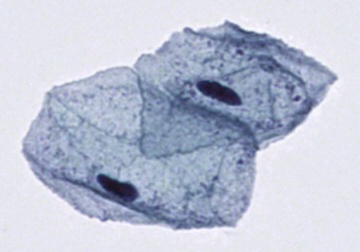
Papanicolaou-stained urine cytology from a healthy person.
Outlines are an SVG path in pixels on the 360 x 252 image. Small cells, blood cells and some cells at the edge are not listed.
Superficial squamous cell at d="M336 75L332 70L280 39L248 32L234 23L226 22L214 28H184L170 36L154 54L140 56L134 64L142 96V148L151 158H169L216 146H244L257 151L258 148L280 140L302 123L310 111L322 102L329 87L336 81Z"
Superficial squamous cell at d="M48 91L41 112L26 134L22 152L34 174L60 198L86 216L106 222L160 224L175 230H191L216 226L230 228L239 222L248 209L254 192L258 145L244 124L212 110L197 94H166L147 85L132 68L125 66L102 70L92 77L62 84Z"
Cells identified: 2 superficial squamous cells.